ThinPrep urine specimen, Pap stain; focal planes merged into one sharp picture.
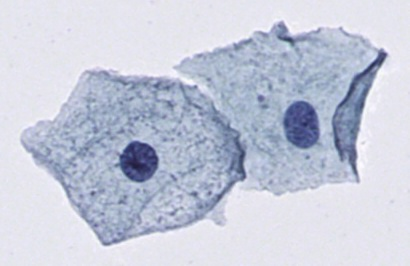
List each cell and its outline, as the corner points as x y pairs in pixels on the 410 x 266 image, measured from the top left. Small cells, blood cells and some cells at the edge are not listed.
Superficial squamous epithelial cell at [178 63 178 74 191 83 189 93 194 109 217 139 239 183 249 191 271 191 284 195 331 183 358 182 357 136 365 109 365 99 379 67 387 57 383 49 373 46 365 37 335 27 323 27 289 37 287 29 278 25 269 33 254 33 239 43 198 53]
Superficial squamous epithelial cell at [21 134 21 143 31 153 33 161 63 185 72 207 90 225 98 240 107 247 149 233 175 231 212 215 224 225 225 218 221 211 223 202 231 189 245 179 245 149 237 131 217 111 208 94 173 77 122 75 109 69 87 70 80 77 75 91 57 117 51 121 39 121]
2 superficial squamous cells.